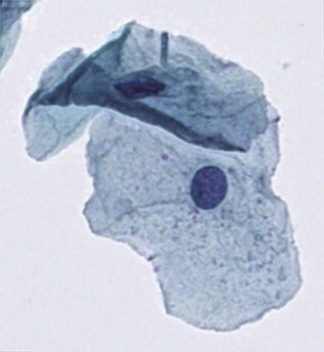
Urine cytology, liquid-based preparation, Papanicolaou stain.
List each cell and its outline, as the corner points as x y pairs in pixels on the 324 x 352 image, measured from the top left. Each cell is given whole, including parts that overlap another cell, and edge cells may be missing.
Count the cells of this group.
In this view: 3 superficial squamous cells.
1. Superficial squamous cell: [68 84 68 95 76 105 111 108 146 124 168 129 190 144 215 150 243 151 274 117 274 110 266 101 262 82 257 75 221 59 191 38 171 36 137 22 125 25 114 40 86 58]
2. Superficial squamous cell: [81 47 67 50 56 57 41 74 25 102 20 124 27 152 33 162 44 164 68 149 85 127 112 102 117 93 117 77 96 63]
3. Superficial squamous cell: [98 110 90 126 86 145 86 164 94 180 94 191 84 206 84 216 95 234 120 240 151 261 162 288 164 308 168 314 203 330 232 332 244 324 260 320 272 308 288 303 300 290 302 276 288 209 274 194 270 184 280 158 280 116 264 98 241 102 215 118 180 118 153 106 141 106 133 112 117 108]